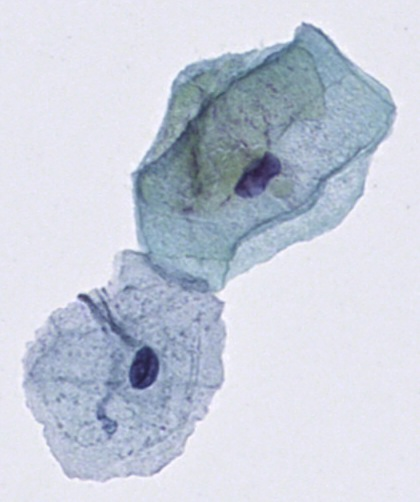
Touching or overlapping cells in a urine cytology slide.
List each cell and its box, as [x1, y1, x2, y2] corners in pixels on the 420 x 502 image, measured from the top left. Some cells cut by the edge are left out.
Superficial squamous cells: [132, 23, 396, 295]; [24, 249, 226, 481]
In this view: 2 superficial squamous cells.